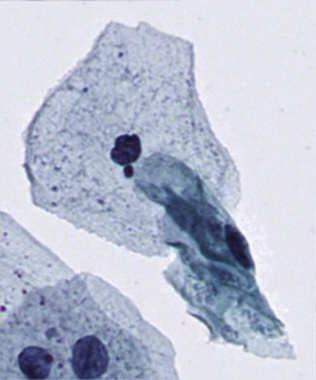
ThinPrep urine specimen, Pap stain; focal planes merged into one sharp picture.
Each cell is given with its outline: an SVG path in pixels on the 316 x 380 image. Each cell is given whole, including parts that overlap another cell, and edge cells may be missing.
1. Superficial squamous cell: d="M111 22L102 30L92 50L49 92L22 134L26 146L24 170L30 182L32 202L36 206L139 254L164 256L172 248L174 240L208 214L231 212L236 208L242 194L240 178L230 154L212 134L198 98L194 76V50L191 44L183 38L165 34L144 22L134 28H128L120 22Z"
2. Superficial squamous cell: d="M139 160L134 171L133 187L142 200L161 207V239L174 254V261L163 271V275L172 291L187 302V313L206 328L211 342L238 345L245 354L258 359L295 361L296 355L283 323L257 286L250 249L238 222L218 202L206 183L182 161L160 152H151Z"
Cells identified: 2 superficial squamous cells.